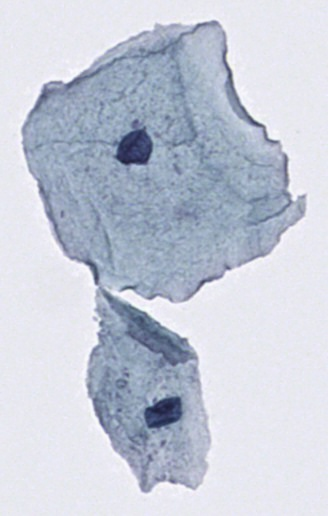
Touching or overlapping cells in a urine cytology slide.
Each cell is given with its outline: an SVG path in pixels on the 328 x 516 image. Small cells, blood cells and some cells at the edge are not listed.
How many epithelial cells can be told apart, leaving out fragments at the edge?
Cells identified: 2 superficial squamous cells.
- d="M216 20L196 26L158 24L147 32L120 42L96 58L89 69L70 83L62 84L57 80L46 83L37 104L22 126V147L26 163L38 184L54 239L65 255L91 268L100 287L117 292L132 290L142 298L162 296L171 302H186L204 283L219 278L236 266L270 254L287 229L298 222L306 211V200L292 195L288 190V157L283 147L269 136L260 122L248 114L241 102L226 60V34Z": superficial squamous cell
- d="M98 288L94 298V310L98 319V342L88 359L86 390L97 420L109 436L112 448L135 472L141 491L150 492L160 482L180 484L194 490L204 482L208 471L210 428L202 397L198 354L184 337L164 328L146 312L130 306L106 289Z": superficial squamous cell